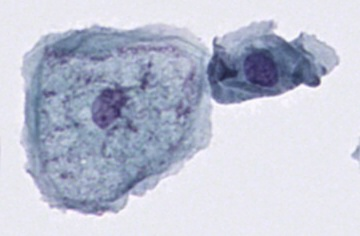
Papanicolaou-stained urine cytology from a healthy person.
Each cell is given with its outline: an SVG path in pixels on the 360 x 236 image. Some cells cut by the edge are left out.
1. Superficial squamous cell: d="M338 55L310 34H302L294 41L286 42L277 35L276 26L272 21L262 20L215 39L212 44V56L206 68L208 88L212 98L221 104H239L252 98H270L300 86L316 88L337 64Z"
2. Superficial squamous cell: d="M190 30L157 22L132 30L90 26L84 30L47 34L36 42L22 62V74L26 80L22 145L26 150V171L36 182L48 205L60 210H76L90 216L119 212L132 196L147 194L162 179L176 174L188 159L209 145L212 140L210 55L206 44Z"
2 superficial squamous cells.